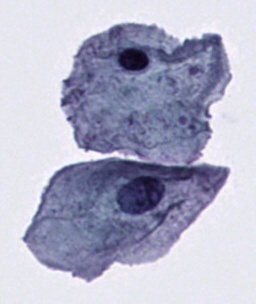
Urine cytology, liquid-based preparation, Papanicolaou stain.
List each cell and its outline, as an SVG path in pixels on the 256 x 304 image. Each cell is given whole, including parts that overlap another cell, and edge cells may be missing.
- d="M89 37L74 58L72 73L62 82L60 106L74 131L77 145L101 154L132 156L144 162L164 166H183L200 159L203 148L212 136L208 108L222 98L232 78L221 37L211 32L190 40H178L159 26L131 22L118 24Z": superficial squamous epithelial cell
- d="M24 242L36 259L46 267L70 272L85 282L96 280L112 262L134 266L159 260L170 252L183 231L211 205L230 176V170L225 166L208 164H154L122 158H104L62 167L54 172L46 184L36 215L24 232Z": superficial squamous epithelial cell
In this view: 2 superficial squamous cells.